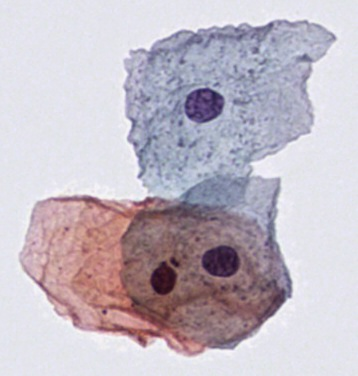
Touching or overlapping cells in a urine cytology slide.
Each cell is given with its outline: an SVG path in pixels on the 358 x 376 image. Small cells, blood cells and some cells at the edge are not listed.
Superficial squamous cell at d="M330 31L301 20H273L265 26L231 24L195 31L179 30L167 38H161L142 54L130 57L127 62L129 75L125 82V114L131 122L127 139L137 156L141 184L153 197L169 205L175 204L197 216H209L235 207L252 174L251 164L271 154H277L290 141L301 138L313 127V106L307 95V81L311 76L313 62L328 51L335 40Z"
Superficial squamous cell at d="M279 178L255 176L250 172L219 174L192 187L181 200L167 202L151 198L137 208L118 236L119 284L136 315L153 326L173 351L184 356H199L209 348L231 350L255 334L265 320L274 315L291 296L293 282L285 266L281 248L275 240L277 200L281 191Z"
Superficial squamous cell at d="M22 236L20 266L41 288L51 310L58 317L79 329L124 334L145 351L151 349L155 341L161 340L170 350L182 356L194 357L200 351L245 337L272 317L285 303L292 287L285 259L267 235L232 210L205 201L179 197L131 200L95 193L51 194L34 202Z"
Cells identified: 3 superficial squamous cells.